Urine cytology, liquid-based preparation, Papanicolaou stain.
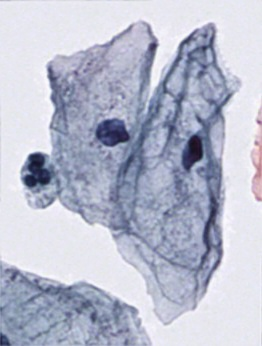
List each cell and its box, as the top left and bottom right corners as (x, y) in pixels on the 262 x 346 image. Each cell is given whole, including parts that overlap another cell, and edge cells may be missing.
Superficial squamous cells: (47, 21), (157, 234); (103, 23), (241, 325)
Cells identified: 2 superficial squamous cells.